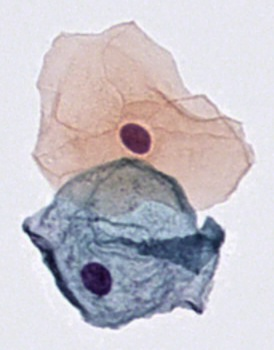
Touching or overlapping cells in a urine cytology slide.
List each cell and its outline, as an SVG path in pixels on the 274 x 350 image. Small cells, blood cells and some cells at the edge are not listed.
1. Superficial squamous cell: d="M57 35L43 59L41 74L37 79L41 117L33 148L34 161L57 190V202L71 211L91 214L108 221L125 222L135 219L146 205H163L175 211L195 213L219 204L232 194L255 163V152L245 139L243 125L231 117H225L205 96L189 94L181 82L175 61L168 52L151 41L137 24L131 21L117 23L97 35Z"
2. Superficial squamous cell: d="M133 157L99 165L73 178L58 190L52 204L26 218L21 226L33 245L41 251L45 266L51 271L65 299L76 306L88 324L103 329H121L136 319L175 309L203 313L213 289L219 265V252L225 240L223 227L214 219H206L200 228H197V217L173 177Z"
2 superficial squamous cells.